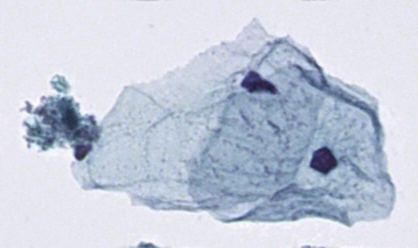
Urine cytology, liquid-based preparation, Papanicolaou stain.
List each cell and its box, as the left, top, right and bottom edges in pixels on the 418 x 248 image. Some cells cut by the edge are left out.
Superficial squamous cells: left=73, top=22, right=341, bottom=214; left=186, top=36, right=393, bottom=228
Cells identified: 2 superficial squamous cells.